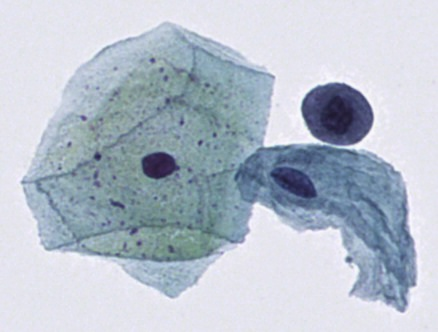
Touching or overlapping cells in a urine cytology slide.
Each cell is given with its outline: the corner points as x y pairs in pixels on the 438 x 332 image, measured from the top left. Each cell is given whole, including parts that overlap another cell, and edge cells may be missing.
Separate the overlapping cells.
Cells identified: 2 superficial squamous cells and 1 urothelial cell.
- [307 92 301 102 301 114 315 138 337 146 355 146 362 141 373 124 373 112 368 101 359 92 339 82 323 84]: urothelial cell
- [166 21 142 34 114 40 71 74 64 86 59 106 45 123 40 145 21 183 25 188 27 205 38 224 39 244 44 250 116 262 133 281 172 300 193 287 214 262 244 245 251 232 252 210 267 174 265 139 270 122 275 78 268 67 258 66 246 54 229 45 210 40 185 25]: superficial squamous cell
- [241 166 237 184 243 195 271 209 293 229 303 232 329 228 342 230 347 262 357 270 357 277 351 288 353 298 381 302 399 312 406 312 411 291 417 283 419 269 417 250 409 226 405 182 394 167 368 150 347 150 321 144 265 146]: superficial squamous cell